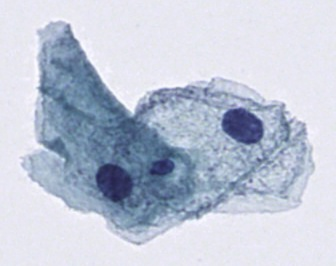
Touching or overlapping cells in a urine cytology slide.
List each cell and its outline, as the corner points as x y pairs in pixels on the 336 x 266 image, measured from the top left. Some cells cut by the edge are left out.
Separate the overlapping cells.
In this view: 2 superficial squamous cells.
- [114 149 114 161 129 181 136 200 175 205 194 195 206 195 214 211 234 215 290 211 299 205 306 183 314 171 308 131 301 120 292 117 288 108 279 101 267 101 249 86 226 79 212 79 204 83 162 87 150 91 137 103 133 121]: superficial squamous cell
- [48 23 38 33 38 100 34 110 34 136 42 148 23 158 23 169 36 183 62 198 73 209 100 214 106 219 112 233 135 245 142 245 187 219 188 210 198 191 196 167 185 151 170 147 157 132 133 119 128 109 105 86 74 39 72 29 67 23]: superficial squamous cell